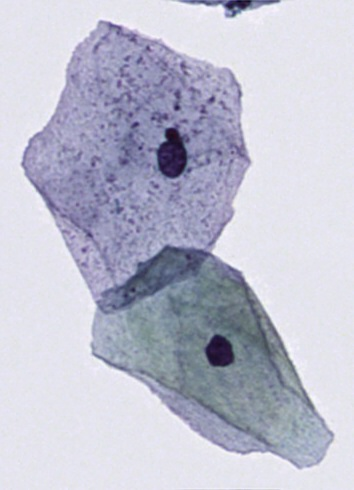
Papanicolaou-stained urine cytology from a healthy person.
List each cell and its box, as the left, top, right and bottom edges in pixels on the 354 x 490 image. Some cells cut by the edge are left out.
Superficial squamous cells: left=21, top=21, right=251, bottom=311; left=91, top=245, right=333, bottom=469
2 superficial squamous cells.